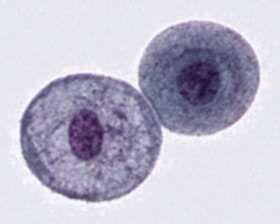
Urine cytology, liquid-based preparation, Papanicolaou stain.
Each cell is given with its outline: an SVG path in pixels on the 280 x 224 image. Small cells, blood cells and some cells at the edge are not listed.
- d="M182 22L158 34L148 45L140 60L138 84L166 130L186 136H209L232 125L250 108L260 82V66L248 42L237 32L214 22Z": superficial squamous cell
- d="M58 78L37 93L22 116L20 145L27 166L44 186L75 200L111 202L127 195L146 178L158 160L162 148V132L157 114L147 99L124 80L100 74H70Z": superficial squamous cell
2 superficial squamous cells.